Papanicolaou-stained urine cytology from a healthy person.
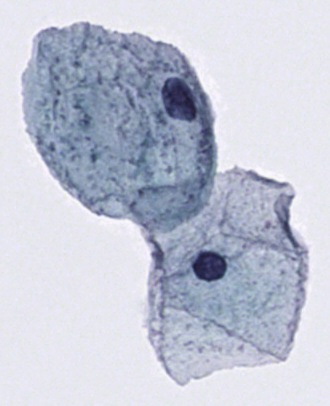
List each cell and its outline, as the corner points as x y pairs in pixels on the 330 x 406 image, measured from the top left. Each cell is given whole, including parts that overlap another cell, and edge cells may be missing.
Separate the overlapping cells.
In this view: 2 superficial squamous cells.
1. Superficial squamous cell: [37 33 33 40 30 63 23 73 25 127 37 151 63 189 97 215 113 219 131 219 141 228 152 231 169 231 198 216 209 205 217 175 217 143 213 132 215 113 195 70 181 51 171 44 149 39 140 33 116 33 90 23 73 23 61 29 47 27]
2. Superficial squamous cell: [291 184 263 177 247 169 228 169 221 173 197 173 175 183 147 185 132 201 129 217 140 227 151 256 149 295 145 313 146 331 157 359 168 376 178 384 187 385 189 381 229 367 256 367 282 363 293 351 295 336 301 323 301 312 307 299 309 250 289 225 289 209 295 197 295 189]